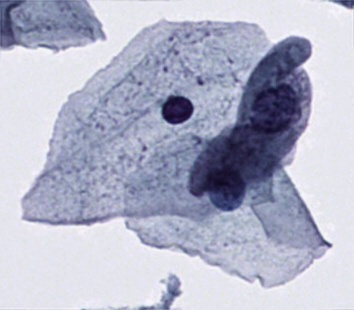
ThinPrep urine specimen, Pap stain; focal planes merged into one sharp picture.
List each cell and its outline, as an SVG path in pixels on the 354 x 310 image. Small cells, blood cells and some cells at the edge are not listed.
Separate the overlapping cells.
Cells identified: 3 superficial squamous cells.
1. Superficial squamous epithelial cell: d="M308 40L303 37H287L276 44L259 63L246 84L239 107V121L233 129L213 139L200 153L191 173L193 191L207 193L223 203L226 189L231 184L241 182L243 185H254L292 162L295 157V145L311 117L313 87L303 69V62L310 51Z"
2. Superficial squamous epithelial cell: d="M263 29L253 23L159 21L138 32L109 65L93 75L85 87L75 91L61 107L49 141L45 167L21 202V214L30 223L92 225L122 217L125 221H135L153 215L178 213L197 199L217 197L225 207L234 206L240 186L249 180L263 177L277 167V161L265 148L258 132L243 117L252 94L261 86L271 61L273 49Z"
3. Superficial squamous epithelial cell: d="M146 157L130 177L123 195V221L146 245L198 257L231 276L264 287L282 286L331 249L278 157L258 132L247 124L239 123L197 149H191L180 141H169L158 146Z"